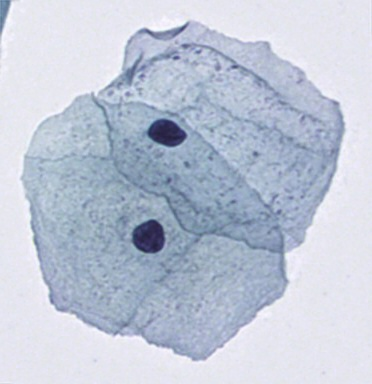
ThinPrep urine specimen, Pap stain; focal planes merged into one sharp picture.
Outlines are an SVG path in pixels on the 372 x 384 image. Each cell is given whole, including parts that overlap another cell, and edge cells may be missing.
Superficial squamous cell at d="M135 33L126 45L120 76L96 96L106 117L112 162L120 174L140 189L163 199L177 222L191 232L218 234L240 240L258 250L280 254L300 246L336 172L344 135V119L338 104L322 96L300 68L277 57L264 41L242 42L227 38L199 22H188L179 28L167 30L143 28Z"
Superficial squamous cell at d="M85 94L71 103L64 112L48 118L38 126L24 158L22 182L30 203L32 238L44 281L50 291V300L56 309L77 316L106 334L140 336L154 346L168 348L178 355L201 362L225 345L263 307L276 302L286 292V238L259 194L243 179L235 165L195 126L178 116L160 112L146 102L126 100L108 106L98 96Z"
Cells identified: 2 superficial squamous cells.